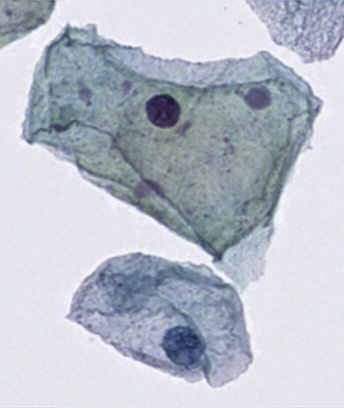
Papanicolaou-stained urine cytology from a healthy person.
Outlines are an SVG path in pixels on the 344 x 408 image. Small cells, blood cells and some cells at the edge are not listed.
Superficial squamous epithelial cell at d="M66 26L46 46L36 65L22 126V138L29 144L46 147L58 159L76 164L80 174L94 186L132 204L178 236L200 246L213 259L214 266L237 287L244 288L262 276L282 190L294 172L298 155L312 138L316 114L323 108L309 83L268 52H258L250 58H228L194 64L177 58H154L142 52L138 46L112 42L102 37L94 24Z"
Superficial squamous epithelial cell at d="M76 290L68 312L72 322L94 332L125 357L158 368L166 374L188 382H208L210 386L220 388L243 375L254 358L240 295L232 284L224 282L211 268L203 264L173 262L140 252L112 256L101 263Z"
Cells identified: 2 superficial squamous cells.